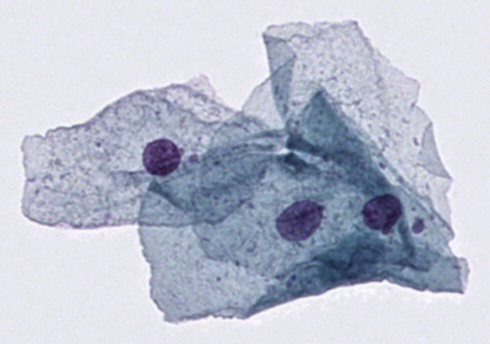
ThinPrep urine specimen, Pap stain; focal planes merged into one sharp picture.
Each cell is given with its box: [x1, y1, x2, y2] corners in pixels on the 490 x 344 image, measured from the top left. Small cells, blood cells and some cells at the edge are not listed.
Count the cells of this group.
In this view: 3 superficial squamous cells.
Superficial squamous epithelial cell at [21, 76, 282, 230]
Superficial squamous epithelial cell at [245, 20, 469, 294]
Superficial squamous epithelial cell at [139, 100, 399, 324]